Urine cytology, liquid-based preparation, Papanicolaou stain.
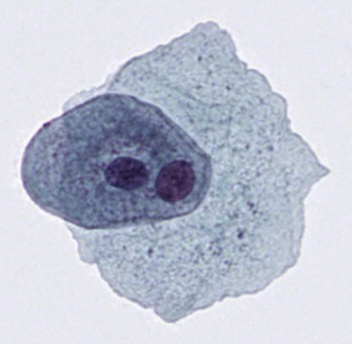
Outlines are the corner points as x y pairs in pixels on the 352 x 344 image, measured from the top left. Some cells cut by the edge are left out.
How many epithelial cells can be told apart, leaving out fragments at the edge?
In this view: 2 superficial squamous cells.
- [216 22 200 22 190 32 128 60 109 77 104 91 70 101 62 115 44 125 32 138 22 163 24 188 40 207 72 224 81 260 96 266 115 293 151 309 168 322 176 322 222 298 254 294 294 265 300 256 300 240 304 234 304 198 310 187 328 174 327 166 317 160 308 144 290 128 284 98 270 88 268 80 261 73 250 69 237 57 229 34]: superficial squamous epithelial cell
- [22 156 22 183 35 203 54 216 87 228 125 228 143 222 160 222 184 216 204 202 212 183 210 160 198 142 163 111 130 96 96 94 75 104 62 116 43 125 32 136]: superficial squamous epithelial cell